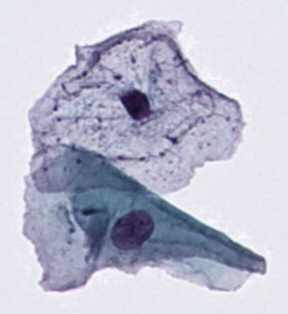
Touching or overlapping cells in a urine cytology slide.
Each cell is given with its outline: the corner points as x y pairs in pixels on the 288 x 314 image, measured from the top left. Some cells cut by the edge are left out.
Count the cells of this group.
In this view: 2 superficial squamous cells.
Superficial squamous cell at [180 22 148 21 138 27 120 31 102 43 76 47 75 65 52 83 28 114 36 151 32 161 32 179 42 189 53 193 84 193 97 189 146 189 167 195 189 184 195 170 204 163 224 161 235 154 244 133 242 108 238 102 218 92 197 76 178 43 182 27]
Superficial squamous cell at [30 158 24 185 26 204 23 230 38 255 40 287 44 292 78 290 92 276 107 268 115 273 131 276 144 273 145 269 159 269 181 283 216 292 232 292 233 295 249 274 260 275 267 271 268 264 264 257 241 246 227 234 202 224 176 205 146 189 97 189 84 193 53 193 42 189 32 179 32 161 36 151]